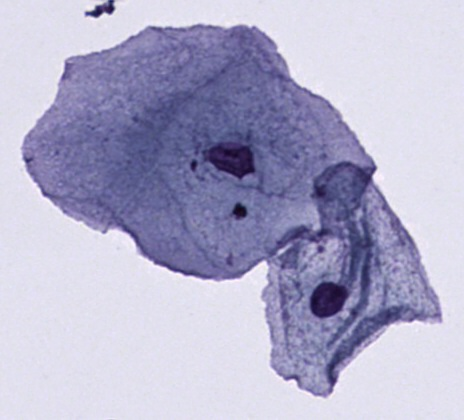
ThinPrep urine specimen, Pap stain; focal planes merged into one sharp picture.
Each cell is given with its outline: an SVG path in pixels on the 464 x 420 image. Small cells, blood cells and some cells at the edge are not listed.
Superficial squamous cell at d="M70 57L64 65L56 99L22 144L27 173L40 186L43 195L70 217L96 230L120 228L134 238L138 251L146 259L181 274L211 280H231L240 277L261 260L268 259L302 236L313 232L342 234L350 228L358 212L362 194L372 180L376 164L365 153L356 134L349 129L337 109L322 97L296 84L275 44L262 31L250 26L219 28L209 24L188 28L150 26L116 48Z"
Superficial squamous cell at d="M338 172L325 179L316 201L317 227L301 231L285 248L270 256L268 282L262 292L272 343V370L283 378L292 380L302 390L321 398L332 394L340 372L360 352L376 342L390 325L418 320L428 324H440L442 321L440 300L422 266L420 252L381 192L371 182H364L355 191L349 192L340 186Z"
In this view: 2 superficial squamous cells.